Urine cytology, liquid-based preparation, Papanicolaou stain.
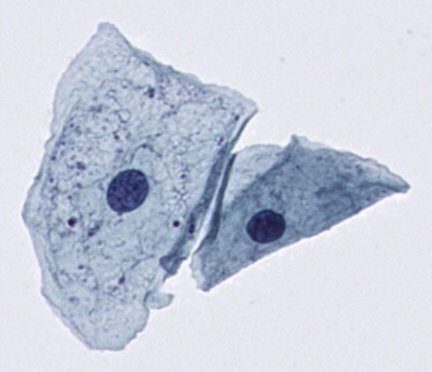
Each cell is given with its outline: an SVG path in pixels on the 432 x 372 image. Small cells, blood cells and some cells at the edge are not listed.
- d="M108 22L97 29L58 83L44 160L22 208V219L30 230L34 252L42 268V294L57 317L90 350H122L139 335L148 321L152 301L163 281L177 273L188 258L212 205L224 188L236 140L249 119L258 112L255 103L232 88L205 84L191 74L160 64L149 53L132 46L113 24Z": superficial squamous epithelial cell
- d="M409 185L385 169L380 162L329 148L302 136L291 137L284 148L274 144H256L237 150L224 160L216 173L217 193L205 226L204 238L192 255V276L201 291L208 292L276 250L328 230L388 196L406 193Z": superficial squamous epithelial cell
Cells identified: 2 superficial squamous cells.